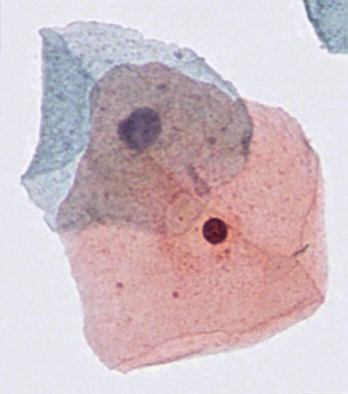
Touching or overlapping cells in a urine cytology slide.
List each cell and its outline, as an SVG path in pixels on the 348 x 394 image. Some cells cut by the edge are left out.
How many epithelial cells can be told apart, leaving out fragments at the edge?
In this view: 2 superficial squamous cells.
- d="M40 30V139L21 181L30 199L47 213L51 227L59 231L102 223L134 225L149 231H170L197 220L206 208L208 196L237 177L250 151L252 122L248 106L238 97V91L189 48L148 41L134 29L94 21H76L61 29L46 27Z": superficial squamous cell
- d="M104 80L96 93L97 105L92 134L76 167L72 189L60 207L48 217L49 223L62 239L64 253L70 261L71 273L76 281L84 313V339L96 357L113 371H135L144 367H156L174 361L243 349L308 319L326 298L330 265L324 228L326 199L322 166L298 121L278 107L242 99H226L198 91L189 85L165 83L131 71L115 73Z": superficial squamous cell